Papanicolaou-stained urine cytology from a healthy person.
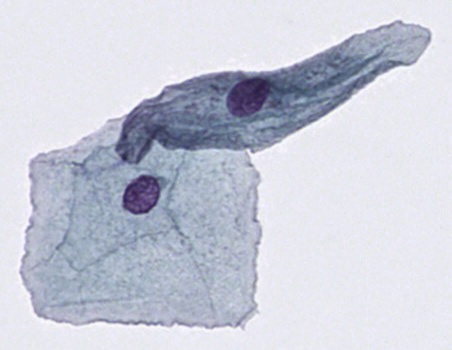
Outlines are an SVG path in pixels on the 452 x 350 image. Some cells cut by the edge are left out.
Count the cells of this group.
In this view: 2 superficial squamous cells.
Superficial squamous cell at d="M432 35L420 25L395 21L359 33L287 68L260 73L220 71L170 85L158 97L140 104L127 116L118 151L126 159L135 161L151 142L177 151L222 149L253 153L272 147L350 101L380 74L414 63L430 44Z"
Superficial squamous cell at d="M32 159L28 168L32 213L26 233L21 274L39 318L56 320L66 327L131 322L154 327L237 328L254 318L259 306L257 264L261 239L258 223L260 176L256 164L250 159L247 144L223 118L202 111H169L143 106L113 117L74 144L43 151Z"